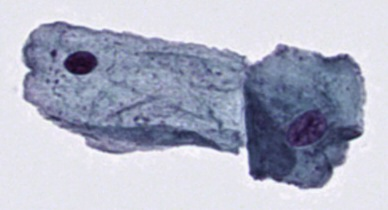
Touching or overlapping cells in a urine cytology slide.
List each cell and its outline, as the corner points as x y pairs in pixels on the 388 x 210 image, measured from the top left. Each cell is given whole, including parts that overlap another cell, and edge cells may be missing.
1. Superficial squamous cell: [23 45 22 61 28 69 22 84 25 100 37 108 44 118 62 129 82 135 93 149 122 154 132 151 158 151 180 145 198 145 224 153 240 153 253 141 277 136 278 131 273 119 255 91 252 66 247 58 233 51 196 43 148 39 127 31 96 31 70 23 40 25 30 33]
2. Superficial squamous cell: [279 45 250 68 244 85 244 123 250 174 259 181 274 179 302 189 320 189 348 157 350 143 366 129 364 77 357 62 345 53 327 57 314 51]
2 superficial squamous cells.